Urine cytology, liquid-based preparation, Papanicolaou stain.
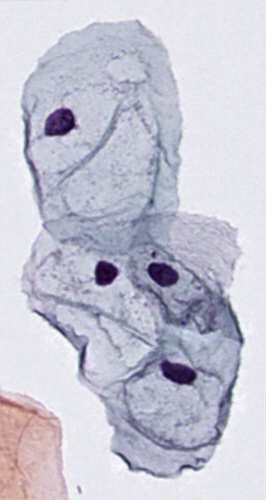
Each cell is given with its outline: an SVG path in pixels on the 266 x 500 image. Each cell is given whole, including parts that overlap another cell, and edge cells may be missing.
Superficial squamous epithelial cell at d="M135 20L95 22L85 29L70 32L62 37L39 60L37 70L25 82L21 98L25 124L23 158L33 178V198L41 214L45 232L55 240L83 248L98 258H126L131 254L161 248L167 239L173 217L179 211L177 177L181 168V112L177 86L169 66V54L155 34Z"
Superficial squamous epithelial cell at d="M227 218L142 214L104 219L63 208L56 211L36 231L26 246L21 283L22 299L31 311L67 333L75 352L77 374L90 392L104 397L121 394L118 392L122 387L146 378L175 358L189 344L237 257L240 238L234 225Z"
Superficial squamous epithelial cell at d="M147 244L126 255L123 265L140 296L161 321L159 339L125 380L97 394L104 404L107 419L115 430L111 441L114 454L135 472L159 478H177L186 472L205 467L213 458L223 438L233 404V389L241 366L243 336L231 303L221 287L207 280L179 281L175 262L168 250L163 246Z"
3 superficial squamous cells.